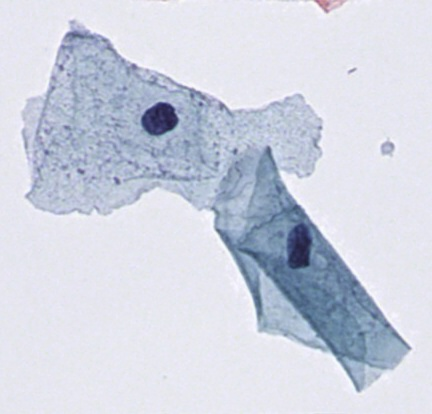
Papanicolaou-stained urine cytology from a healthy person.
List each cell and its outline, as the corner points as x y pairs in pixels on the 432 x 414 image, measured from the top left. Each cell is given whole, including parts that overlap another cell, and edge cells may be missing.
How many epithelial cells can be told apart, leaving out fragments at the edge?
In this view: 2 superficial squamous cells.
- [22 111 22 138 30 168 28 199 33 206 51 213 76 211 108 215 131 204 155 187 181 195 198 209 216 209 247 194 268 173 278 174 281 171 302 179 311 176 322 155 322 121 300 94 274 101 266 107 233 111 208 94 179 85 162 73 133 65 118 55 105 37 90 31 78 21 69 26 59 45 46 95 31 98]: superficial squamous cell
- [239 156 228 169 220 185 214 205 214 227 224 245 230 249 250 289 259 331 288 337 300 345 332 353 351 378 354 387 359 391 366 391 381 374 400 365 410 350 410 343 390 325 349 266 340 259 327 238 296 203 281 179 272 151 258 149]: superficial squamous cell